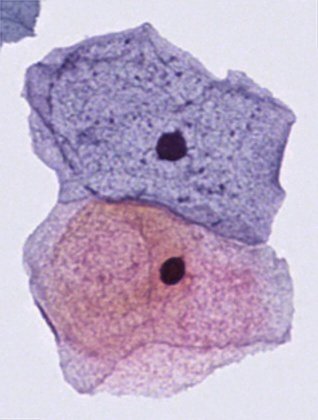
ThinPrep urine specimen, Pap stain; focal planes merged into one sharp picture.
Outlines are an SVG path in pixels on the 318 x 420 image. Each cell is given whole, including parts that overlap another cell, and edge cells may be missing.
1. Superficial squamous epithelial cell: d="M28 68L23 98L31 108V146L36 155L56 172L61 203L68 206L100 204L113 210H129L139 218L166 212L184 222L209 228L213 234L232 242L266 243L276 212L285 200L279 172L295 114L289 106L250 81L243 72L234 70L221 80L213 77L191 54L163 40L150 24L123 32L95 36L73 46L57 48Z"
2. Superficial squamous epithelial cell: d="M25 243L23 264L29 276L31 295L55 335L61 371L67 383L81 394L107 392L115 396L171 398L199 384L213 370L233 364L245 356L277 348L291 338L293 283L289 267L281 256L266 243L255 240L237 220L213 218L207 214L189 216L175 211L163 202L134 196H86L75 202L59 203L35 228Z"
In this view: 2 superficial squamous cells.